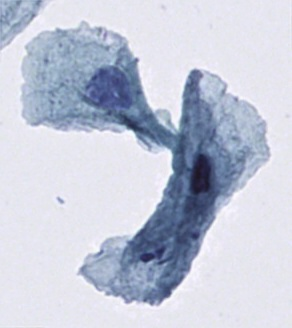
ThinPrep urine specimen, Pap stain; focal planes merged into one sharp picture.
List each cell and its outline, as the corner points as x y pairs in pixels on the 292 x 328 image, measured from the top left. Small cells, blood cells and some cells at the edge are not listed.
- [29 44 22 62 22 114 29 124 78 132 130 130 148 150 166 150 176 146 178 136 172 129 170 119 148 108 140 86 138 62 120 34 86 22 71 30 50 30 36 36]: superficial squamous cell
- [215 74 203 70 190 72 182 102 178 130 180 138 172 154 174 174 164 188 162 202 148 224 134 238 108 238 82 262 78 274 102 294 116 296 124 302 141 302 151 306 162 304 186 277 206 232 223 206 254 176 260 166 269 161 267 124 254 106 232 96 222 79]: superficial squamous cell
Cells identified: 2 superficial squamous cells.